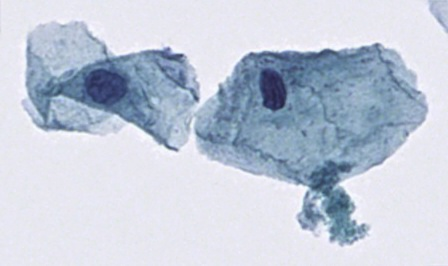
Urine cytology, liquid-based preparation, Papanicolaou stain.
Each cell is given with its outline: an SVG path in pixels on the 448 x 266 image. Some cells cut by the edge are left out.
Superficial squamous epithelial cell at d="M30 32L26 40L28 95L22 105L42 130L108 135L120 130L124 123L140 127L170 150L178 151L185 146L190 137L193 113L200 102V85L196 71L185 55L168 49L114 57L82 21L46 23Z"
Superficial squamous epithelial cell at d="M428 104L418 89L416 75L406 67L396 51L380 44L341 51L326 49L313 53L263 51L250 53L238 61L232 75L200 107L194 117L192 131L197 149L212 161L256 175L308 185L314 189H326L388 159L425 120Z"
In this view: 2 superficial squamous cells.